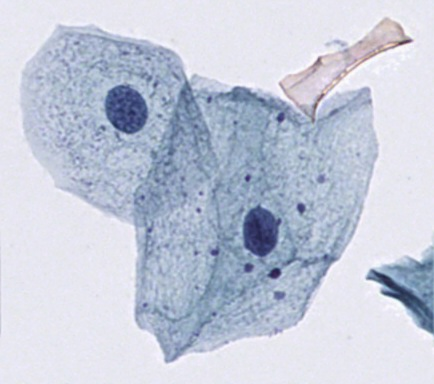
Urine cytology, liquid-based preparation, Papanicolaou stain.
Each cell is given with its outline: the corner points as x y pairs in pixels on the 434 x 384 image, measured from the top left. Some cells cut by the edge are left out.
- [59 26 25 66 21 78 23 131 35 157 46 168 56 186 79 196 101 211 137 226 151 226 190 199 205 194 219 170 219 158 201 106 188 82 185 67 176 53 147 40 111 36 97 26]: superficial squamous cell
- [368 89 339 92 328 99 317 114 306 114 269 92 245 86 229 88 203 76 192 76 187 80 187 86 167 130 163 148 138 190 133 213 137 228 135 320 138 327 151 332 156 338 166 362 173 362 188 352 210 352 231 340 277 334 297 324 304 316 328 269 343 256 361 218 373 164 379 152 373 128 373 100]: superficial squamous cell
In this view: 2 superficial squamous cells.